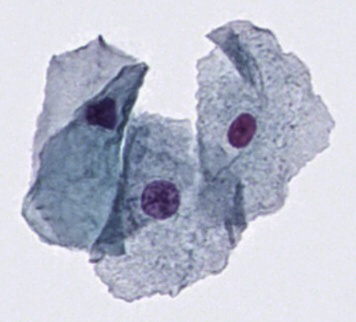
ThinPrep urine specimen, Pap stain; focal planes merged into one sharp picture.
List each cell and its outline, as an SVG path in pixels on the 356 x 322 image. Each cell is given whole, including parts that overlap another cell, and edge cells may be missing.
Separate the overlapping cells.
3 superficial squamous cells.
1. Superficial squamous cell: d="M232 21L209 33L208 40L212 41L213 47L196 66V150L202 172L200 207L203 213L235 231H242L248 221L262 215H272L281 208L288 197V181L310 159L327 148L334 121L326 105L312 89L308 67L296 55L284 52L274 35L264 27L246 21Z"
2. Superficial squamous cell: d="M102 37L74 51L54 56L48 64L44 107L38 119L32 152V181L22 202L23 218L44 243L78 251L88 249L100 237L120 202L124 179L120 142L148 71L146 63L133 59Z"
3. Superficial squamous cell: d="M183 119H172L158 113H138L126 130L122 147L124 171L108 220L88 248V259L98 279L112 296L121 301H139L152 295L176 297L192 283L208 275L221 273L228 265L230 251L247 225L248 217L239 179L225 160L201 145L194 137L189 123Z"